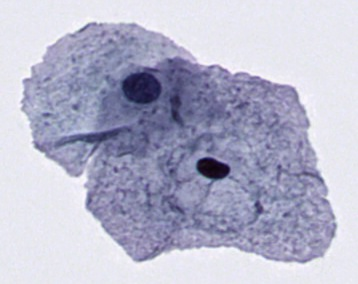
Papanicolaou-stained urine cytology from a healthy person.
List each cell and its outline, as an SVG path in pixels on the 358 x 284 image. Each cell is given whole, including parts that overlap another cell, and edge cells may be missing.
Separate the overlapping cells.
Cells identified: 2 superficial squamous cells.
Superficial squamous cell at d="M23 84L21 107L31 123L34 146L71 175L81 176L88 159L96 153L143 154L163 146L179 132L209 127L217 120L223 106V84L227 73L220 66H199L190 53L169 39L136 24L94 22L65 35L49 46L43 60L34 65Z"
Superficial squamous cell at d="M89 160L85 207L97 218L105 232L136 262H145L171 250L231 246L278 262L304 264L323 255L335 236L337 225L333 210L327 202V186L320 176L317 156L307 138L309 118L295 89L285 84L269 82L245 72L231 74L220 66L171 67L165 72L167 90L161 102L147 108L134 123L107 132Z"